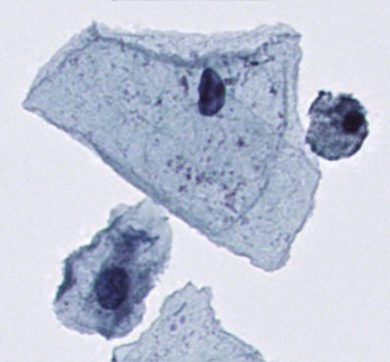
Urine cytology, liquid-based preparation, Papanicolaou stain.
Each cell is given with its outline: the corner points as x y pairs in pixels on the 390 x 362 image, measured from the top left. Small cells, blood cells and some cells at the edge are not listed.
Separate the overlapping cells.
3 superficial squamous cells.
Superficial squamous cell at [323 91 315 97 309 107 309 124 305 139 310 148 323 160 342 161 351 158 360 150 369 133 367 111 360 101 351 95 334 95]
Superficial squamous cell at [39 70 23 101 25 109 43 117 47 123 95 151 133 187 189 223 213 243 247 258 254 266 265 271 277 271 288 261 295 237 315 209 315 192 321 180 319 161 308 149 297 106 297 82 301 62 301 40 297 31 285 23 261 25 248 31 226 31 214 35 185 35 154 29 129 33 94 23 67 41]
Superficial squamous cell at [158 203 147 199 135 205 116 206 109 215 108 226 101 229 90 244 73 251 63 261 63 281 53 301 55 314 62 324 77 333 94 333 111 341 118 341 143 321 147 311 147 299 169 262 173 241 169 218]